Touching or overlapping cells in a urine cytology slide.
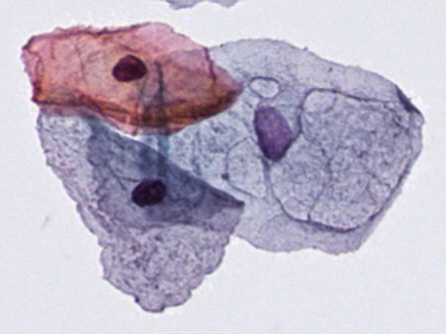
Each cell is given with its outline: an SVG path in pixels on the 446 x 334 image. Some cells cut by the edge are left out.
1. Superficial squamous epithelial cell: d="M241 84L213 59L208 49L193 43L189 37L177 33L171 25L161 21H145L121 27H59L28 39L21 48V61L31 83V100L34 103L64 115L99 121L125 135H137L148 141H157L224 112L239 99Z"
2. Superficial squamous epithelial cell: d="M162 65L157 95L143 116V132L148 137L161 140V154L145 164L144 172L157 178L163 187L160 199L147 203L156 217L164 222L210 225L229 231L259 249L275 253L317 249L331 255H344L361 247L381 223L401 193L410 169L423 149V117L398 86L379 74L323 60L307 49L293 47L285 41H232L213 49L173 57Z"
3. Superficial squamous epithelial cell: d="M54 96L41 107L37 117L39 141L48 167L61 179L67 195L76 202L85 227L101 245L104 277L149 313H161L170 307L184 304L201 281L220 265L227 243L241 217L240 203L235 197L168 162L147 145L127 139L106 126L99 116L96 105L77 93H61Z"
3 superficial squamous cells.